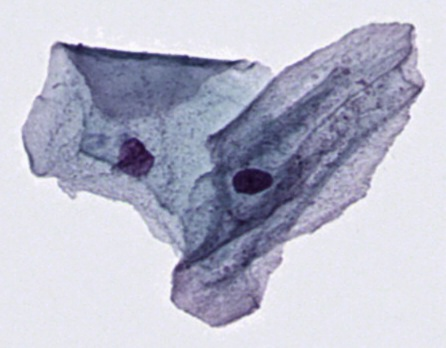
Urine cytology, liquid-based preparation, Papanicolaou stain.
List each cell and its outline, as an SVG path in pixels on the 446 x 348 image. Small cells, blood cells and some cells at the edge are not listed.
- d="M51 46L47 78L21 130L29 169L35 176L55 178L62 190L70 196H77L81 192H93L109 200L130 203L139 210L154 237L190 258L206 256L250 231L285 190L297 140L309 127L313 114L306 105L289 95L266 65L251 60H203L184 54L117 52L85 44L63 42Z": superficial squamous cell
- d="M413 25L408 22H375L348 32L337 42L323 47L276 75L237 118L212 135L207 149L213 168L195 184L183 217V258L177 262L171 275V302L214 328H222L253 314L263 300L271 272L281 263L283 244L291 238L309 234L331 223L366 195L373 172L408 122L409 108L425 85L417 68Z": superficial squamous cell
2 superficial squamous cells.